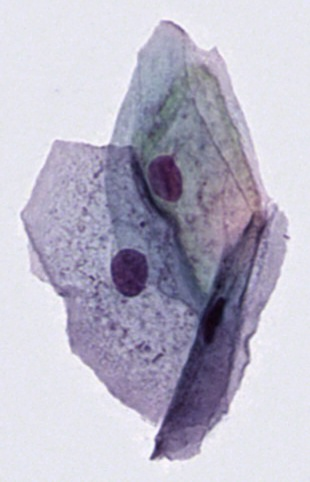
Touching or overlapping cells in a urine cytology slide.
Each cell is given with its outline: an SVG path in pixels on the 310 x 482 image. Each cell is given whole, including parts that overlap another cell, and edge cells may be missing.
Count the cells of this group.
In this view: 3 superficial squamous cells.
- d="M163 21L139 52L129 91L119 111L113 140L103 149L105 184L113 225L120 237L143 249L168 294L179 298L203 317L215 304L235 303L241 299L253 277L255 263L263 250L270 251L272 263L278 272L285 255L287 229L279 226L280 211L264 191L249 128L222 57L214 49H197L187 33L176 23Z": superficial squamous epithelial cell
- d="M55 141L45 166L37 177L33 193L21 211V221L29 238L31 272L39 280L49 283L64 299L67 305V337L71 350L93 369L110 393L124 405L135 409L151 424L159 425L173 435L190 433L193 443L198 446L203 435L228 409L236 388L232 379L231 351L219 337V327L211 305L214 289L197 273L187 253L181 219L171 203L154 189L147 166L138 150L122 143L99 147L89 143Z": superficial squamous epithelial cell
- d="M276 206L261 209L243 221L217 265L208 292L194 319L183 362L155 433L150 453L155 460H188L196 456L241 389L267 299L282 269L286 254L285 222L280 209Z": superficial squamous epithelial cell